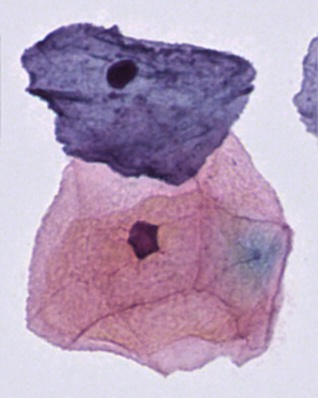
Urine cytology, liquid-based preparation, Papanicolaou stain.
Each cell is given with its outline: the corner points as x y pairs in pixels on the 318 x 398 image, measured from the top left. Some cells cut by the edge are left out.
Superficial squamous epithelial cell at [21 55 21 64 31 80 28 91 47 103 56 115 55 136 71 159 105 163 123 176 148 175 172 185 188 180 224 139 243 112 256 78 255 68 251 63 231 53 212 51 195 45 167 45 157 41 130 39 116 27 99 27 90 23 73 23 55 29]
Superficial squamous epithelial cell at [73 157 61 173 55 199 35 233 25 304 25 325 29 331 59 349 96 351 127 357 159 375 171 375 177 371 196 371 223 357 232 360 235 365 243 365 265 353 271 345 275 323 285 300 283 275 295 237 283 215 280 199 266 178 257 171 241 141 227 130 209 123 184 124 154 113 131 138 104 143 94 157]
2 superficial squamous cells.